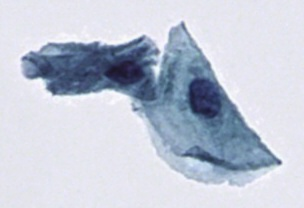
Papanicolaou-stained urine cytology from a healthy person.
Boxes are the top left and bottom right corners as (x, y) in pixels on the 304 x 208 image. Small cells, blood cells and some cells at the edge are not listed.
1. Superficial squamous epithelial cell: (20, 38), (160, 104)
2. Superficial squamous epithelial cell: (138, 22), (280, 186)
In this view: 2 superficial squamous cells.